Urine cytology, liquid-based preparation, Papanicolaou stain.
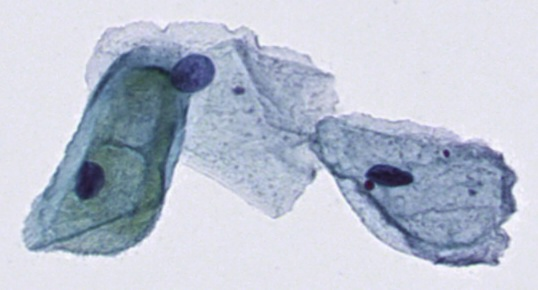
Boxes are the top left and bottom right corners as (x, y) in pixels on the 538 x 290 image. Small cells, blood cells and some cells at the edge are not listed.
1. Superficial squamous epithelial cell: (87, 21), (339, 219)
2. Superficial squamous epithelial cell: (22, 41), (198, 259)
3. Superficial squamous epithelial cell: (309, 113), (517, 267)
Cells identified: 3 superficial squamous cells.